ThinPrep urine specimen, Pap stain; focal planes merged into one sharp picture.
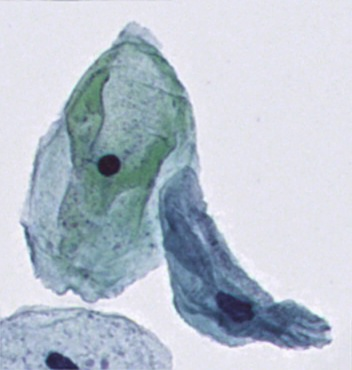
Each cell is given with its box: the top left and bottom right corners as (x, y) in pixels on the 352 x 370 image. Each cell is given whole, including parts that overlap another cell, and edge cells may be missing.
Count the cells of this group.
In this view: 2 superficial squamous cells.
Superficial squamous cells: (20, 23), (200, 303); (158, 171), (332, 349)